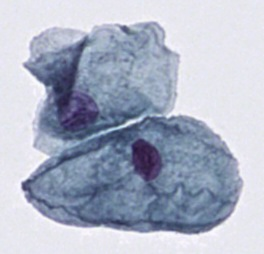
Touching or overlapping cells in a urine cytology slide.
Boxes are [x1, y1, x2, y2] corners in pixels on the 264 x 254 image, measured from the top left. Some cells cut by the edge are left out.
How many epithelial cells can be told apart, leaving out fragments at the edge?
Cells identified: 3 superficial squamous cells.
Superficial squamous epithelial cell at [24, 26, 88, 105]
Superficial squamous epithelial cell at [31, 21, 181, 161]
Superficial squamous epithelial cell at [20, 113, 245, 234]